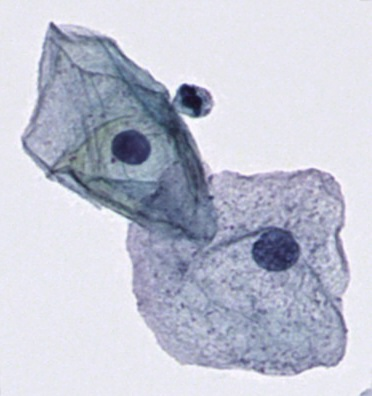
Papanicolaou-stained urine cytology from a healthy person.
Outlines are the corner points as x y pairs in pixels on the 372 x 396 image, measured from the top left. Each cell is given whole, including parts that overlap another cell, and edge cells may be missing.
Superficial squamous epithelial cell at [50 24 38 66 38 98 22 136 22 148 47 179 90 200 94 206 122 215 161 238 181 238 199 246 208 244 218 230 218 213 210 188 210 170 202 160 200 150 178 108 170 101 166 88 132 62 112 38 80 26]
Superficial squamous epithelial cell at [169 175 144 202 138 216 130 222 126 233 126 250 132 262 132 290 138 312 160 346 180 364 194 364 220 370 251 370 264 376 296 376 312 368 334 368 339 365 348 343 348 331 342 314 342 297 350 282 350 270 340 242 340 230 344 226 344 199 340 184 330 174 312 168 291 172 276 170 261 174 211 174 206 168]
Cells identified: 2 superficial squamous cells.